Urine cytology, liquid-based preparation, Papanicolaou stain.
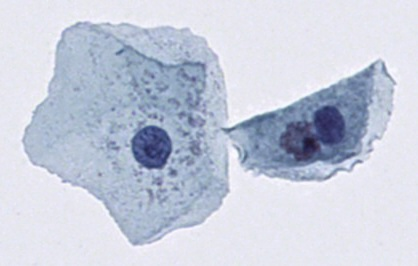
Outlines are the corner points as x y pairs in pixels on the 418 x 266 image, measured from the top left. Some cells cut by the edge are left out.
Superficial squamous epithelial cell at [385 61 377 59 361 73 289 107 257 115 234 125 227 136 241 167 249 173 265 177 322 183 335 177 337 173 350 171 364 162 375 142 387 129 393 111 395 81 387 70]
Superficial squamous epithelial cell at [65 29 57 45 55 71 49 83 48 97 35 109 23 135 23 147 35 165 47 169 69 184 87 189 101 199 126 238 135 245 148 245 161 239 169 231 198 225 218 209 229 192 225 78 219 59 211 47 190 30 173 27 135 27 126 23 76 23]
Cells identified: 2 superficial squamous cells.